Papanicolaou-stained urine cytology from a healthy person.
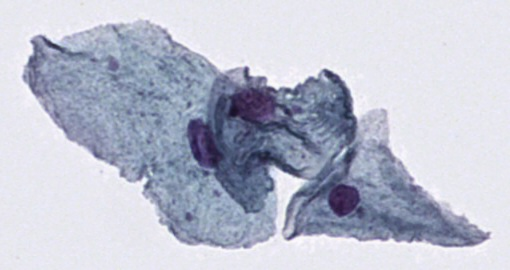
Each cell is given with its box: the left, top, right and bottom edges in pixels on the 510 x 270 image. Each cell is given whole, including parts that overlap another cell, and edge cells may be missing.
Superficial squamous cells: left=23, top=19, right=278, bottom=249; left=211, top=67, right=357, bottom=213; left=281, top=109, right=489, bottom=247
Cells identified: 3 superficial squamous cells.